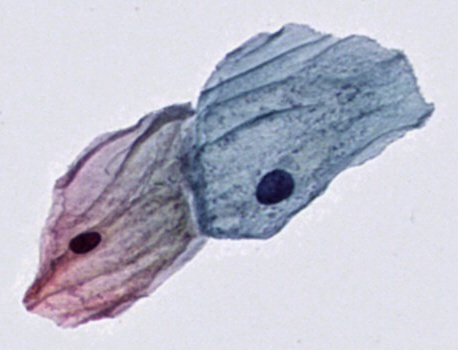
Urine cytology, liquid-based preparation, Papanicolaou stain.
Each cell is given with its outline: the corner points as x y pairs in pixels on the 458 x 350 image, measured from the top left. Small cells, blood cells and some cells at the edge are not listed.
- [406 54 399 49 381 47 377 41 364 35 336 39 331 35 318 33 306 25 291 23 275 33 260 33 251 37 247 43 223 58 207 79 197 99 195 129 199 144 183 161 187 184 193 197 194 214 201 231 211 239 269 239 303 207 319 197 334 176 348 167 367 162 407 131 413 131 428 122 433 114 433 105 419 95 415 73]: superficial squamous epithelial cell
- [191 106 175 103 151 112 137 125 96 137 73 161 68 171 58 178 53 186 51 210 39 241 37 277 23 296 25 309 34 315 51 319 55 325 65 329 73 329 89 321 115 318 127 311 135 301 151 295 199 253 199 249 205 245 205 231 201 221 205 168 201 155 201 133]: superficial squamous epithelial cell
In this view: 2 superficial squamous cells.